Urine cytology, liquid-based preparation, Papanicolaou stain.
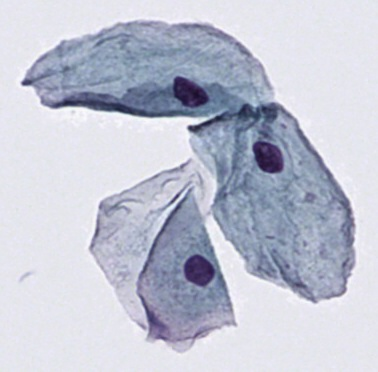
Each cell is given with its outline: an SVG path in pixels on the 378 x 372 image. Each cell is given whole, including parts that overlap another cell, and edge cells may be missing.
1. Superficial squamous epithelial cell: d="M24 80L25 86L32 87L42 104L48 108L72 106L100 112H117L135 118H191L200 121L197 126L207 122L249 126L258 111L273 100L270 80L255 56L241 42L205 22L168 24L157 20H135L114 24L95 34L61 42L31 66Z"
2. Superficial squamous epithelial cell: d="M194 126L189 136L191 147L217 179L213 218L219 222L224 235L243 257L248 272L257 278L285 286L309 302H322L343 295L349 274L357 262V226L353 209L338 181L301 132L295 116L276 102H269L257 108L243 106Z"
3. Superficial squamous epithelial cell: d="M197 160H187L128 190L107 196L97 210L95 234L89 246L91 256L114 288L128 315L144 327L150 341L166 342L179 352H187L197 341L216 329L235 324L227 282L207 227L209 179Z"
Cells identified: 3 superficial squamous cells.